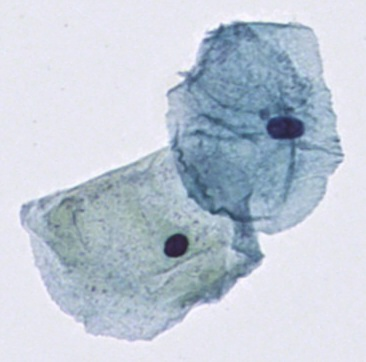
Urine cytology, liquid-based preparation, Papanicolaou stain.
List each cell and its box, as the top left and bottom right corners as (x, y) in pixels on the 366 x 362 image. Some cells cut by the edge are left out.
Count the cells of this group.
In this view: 2 superficial squamous cells.
Superficial squamous cells: (165, 21), (343, 235); (19, 131), (264, 341)